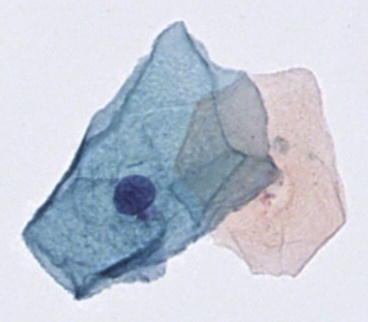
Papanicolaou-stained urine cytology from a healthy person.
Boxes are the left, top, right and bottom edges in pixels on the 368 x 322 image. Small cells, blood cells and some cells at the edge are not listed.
Superficial squamous cells: left=22, top=21, right=278, bottom=299; left=170, top=67, right=348, bottom=277
In this view: 2 superficial squamous cells.